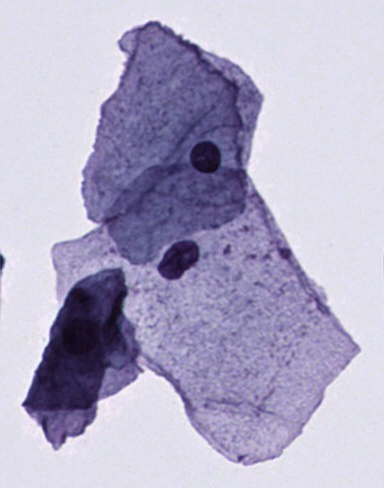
Touching or overlapping cells in a urine cytology slide.
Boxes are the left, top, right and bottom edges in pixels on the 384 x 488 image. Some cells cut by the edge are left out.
Superficial squamous cells: left=82, top=20, right=262, bottom=264; left=50, top=148, right=360, bottom=464; left=22, top=282, right=142, bottom=448
3 superficial squamous cells.